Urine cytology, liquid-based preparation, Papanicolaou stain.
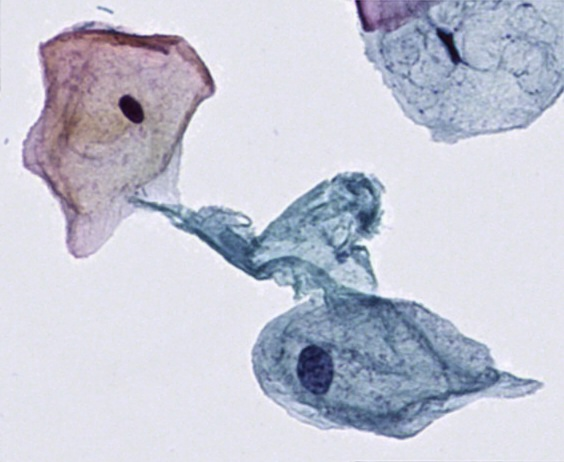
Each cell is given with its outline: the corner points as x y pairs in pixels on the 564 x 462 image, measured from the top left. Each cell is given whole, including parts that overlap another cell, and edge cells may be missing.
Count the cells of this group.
Cells identified: 2 superficial squamous cells.
- [181 37 135 35 99 21 83 21 73 24 38 45 46 99 42 115 30 127 24 140 22 165 43 180 59 203 66 220 66 246 77 259 84 259 99 250 110 239 119 222 137 207 149 209 178 202 182 139 198 105 216 91 204 62]: superficial squamous cell
- [252 348 254 377 265 394 296 420 320 429 358 429 384 437 410 439 436 420 475 400 520 399 544 388 543 382 538 379 522 379 502 370 492 360 486 345 466 337 449 320 414 301 385 299 373 293 335 285 321 289 294 309 272 319 260 331]: superficial squamous cell